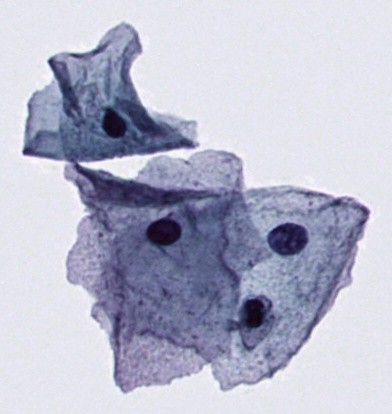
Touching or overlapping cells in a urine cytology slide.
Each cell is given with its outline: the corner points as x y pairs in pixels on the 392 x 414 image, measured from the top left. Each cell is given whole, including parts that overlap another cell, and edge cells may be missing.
- [199 123 188 115 161 115 139 102 128 81 128 68 142 53 143 41 138 29 131 22 121 21 112 25 92 50 51 54 46 57 52 78 49 83 37 89 27 102 21 146 25 156 42 157 51 161 113 162 134 155 181 151 193 144 196 147]: superficial squamous epithelial cell
- [229 151 201 150 182 158 148 158 140 163 128 179 125 174 116 179 105 168 78 159 67 161 63 168 63 174 76 190 78 199 87 207 86 215 75 230 72 248 65 260 65 280 68 284 95 291 96 300 91 316 110 343 116 385 122 393 168 384 181 375 196 372 219 359 226 351 237 326 241 306 240 275 245 270 262 264 272 255 273 249 263 240 252 222 244 198 241 168 237 158]: superficial squamous epithelial cell
- [364 204 353 197 336 197 290 185 255 187 212 199 196 237 184 251 183 258 192 292 208 299 218 314 217 323 202 333 196 344 211 365 221 390 230 391 239 385 255 385 283 370 305 345 316 325 334 305 338 293 352 282 352 266 356 261 358 242 366 231 370 217]: superficial squamous epithelial cell
In this view: 3 superficial squamous cells.